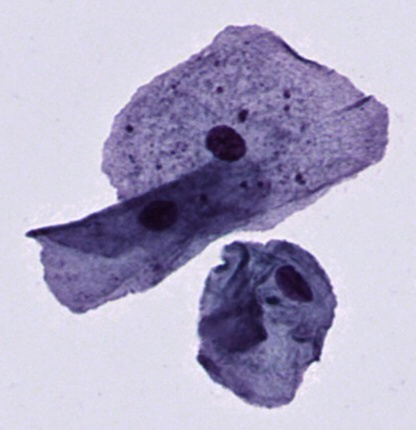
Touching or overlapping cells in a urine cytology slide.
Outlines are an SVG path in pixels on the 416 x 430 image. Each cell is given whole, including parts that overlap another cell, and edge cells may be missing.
- d="M380 101L363 95L348 79L328 66L296 55L284 40L263 26L230 25L219 32L208 47L135 92L113 121L109 137L102 147L101 167L103 174L120 195L122 205L146 231L160 234L201 233L218 237L238 227L250 233H263L276 227L294 211L304 209L318 200L336 183L352 178L381 160L388 144V113Z": superficial squamous cell
- d="M249 169L211 160L194 171L149 191L132 195L86 219L28 232V237L36 239L42 247L40 258L48 289L62 305L74 313H86L112 299L146 291L184 265L214 238L235 226V210L226 198L223 186L228 179L245 175Z": superficial squamous cell
- d="M283 239H272L267 243L232 241L222 250V261L210 270L200 298L198 335L202 343L198 349V363L213 381L246 403L263 409H279L294 399L304 373L322 353L324 338L336 311V295L326 271L311 254Z": superficial squamous cell
3 superficial squamous cells.